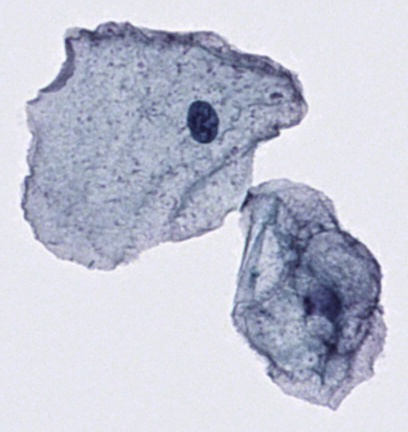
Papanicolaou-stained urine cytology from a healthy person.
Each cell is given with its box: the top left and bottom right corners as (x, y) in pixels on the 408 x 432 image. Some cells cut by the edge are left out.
Superficial squamous cells: (22, 22), (308, 270); (232, 179), (388, 410)
2 superficial squamous cells.